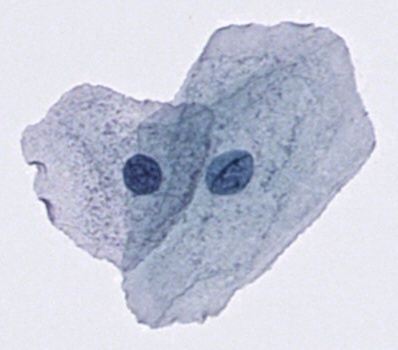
Touching or overlapping cells in a urine cytology slide.
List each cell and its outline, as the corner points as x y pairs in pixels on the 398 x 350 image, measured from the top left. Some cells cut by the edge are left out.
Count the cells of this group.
Cells identified: 2 superficial squamous cells.
1. Superficial squamous epithelial cell: [76 86 67 91 39 123 24 130 21 135 21 155 35 168 33 190 46 208 51 223 88 254 115 263 122 271 129 271 158 248 202 186 213 153 213 116 209 110 197 105 133 99 102 85]
2. Superficial squamous epithelial cell: [327 28 285 21 272 27 249 23 217 30 189 71 174 101 157 104 142 121 137 130 139 155 129 172 133 202 127 218 127 234 121 261 127 307 141 324 153 329 162 329 172 323 201 323 220 314 237 289 262 276 284 248 319 217 327 203 360 170 375 148 375 131 355 87 353 63 347 45 342 38]